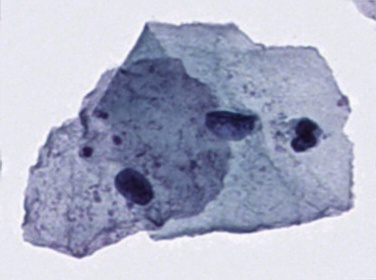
ThinPrep urine specimen, Pap stain; focal planes merged into one sharp picture.
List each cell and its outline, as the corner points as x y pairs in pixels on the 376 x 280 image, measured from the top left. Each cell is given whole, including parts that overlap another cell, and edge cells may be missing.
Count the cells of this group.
2 superficial squamous cells.
1. Superficial squamous epithelial cell: [84 100 80 121 88 138 104 156 120 166 120 172 116 176 118 190 141 211 144 230 155 240 171 240 211 232 251 234 294 226 326 216 338 216 353 207 354 145 343 134 344 124 350 116 350 102 340 92 324 57 312 46 260 45 231 22 170 24 150 20 126 56 122 68 106 72 97 89]
2. Superficial squamous epithelial cell: [254 123 244 114 230 112 219 106 203 83 168 57 156 56 109 70 83 100 80 115 56 126 39 150 37 160 28 174 28 185 24 194 22 238 33 246 85 258 100 248 118 243 130 234 142 230 154 234 168 221 195 216 220 193 231 164 232 147 236 141 254 130]